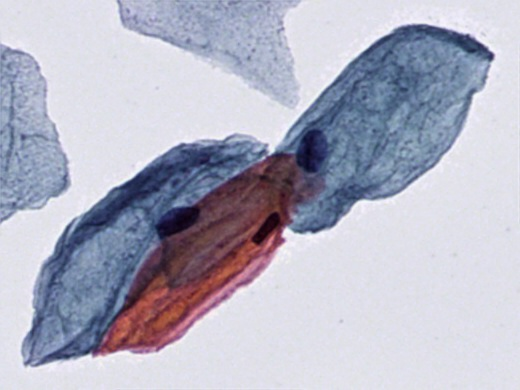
ThinPrep urine specimen, Pap stain; focal planes merged into one sharp picture.
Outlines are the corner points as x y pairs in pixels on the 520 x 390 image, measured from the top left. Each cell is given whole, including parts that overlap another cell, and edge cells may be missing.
- [493 53 470 35 433 25 404 25 378 39 358 55 286 133 278 155 292 160 291 168 280 176 280 205 293 230 300 233 319 233 330 229 359 199 386 199 400 193 427 172 450 149 463 129 473 94 486 84 488 69 494 59]: superficial squamous epithelial cell
- [293 157 284 151 268 155 263 142 244 133 232 134 218 141 202 139 193 143 181 143 154 160 132 180 113 188 92 209 72 219 57 241 52 255 38 271 32 294 32 325 22 342 22 359 25 365 41 367 46 363 70 361 87 354 104 357 120 351 155 353 178 341 200 317 228 299 238 288 252 283 272 263 284 241 292 214 286 182 296 170]: superficial squamous epithelial cell
Cells identified: 2 superficial squamous cells.